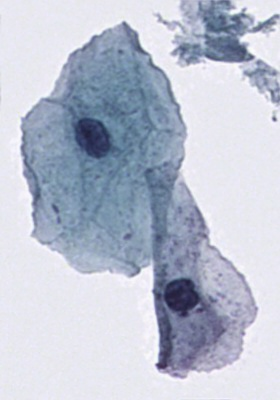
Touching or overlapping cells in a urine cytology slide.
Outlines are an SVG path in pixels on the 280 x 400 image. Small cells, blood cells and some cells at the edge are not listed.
- d="M123 22L102 31L88 44L73 52L64 64L52 94L35 105L24 116L20 152L22 171L32 194V236L60 253L83 274L106 270L124 276H136L152 262L154 247L162 232V221L170 204L172 190L180 179V168L184 162L186 128L166 74L142 48L132 26Z": superficial squamous epithelial cell
- d="M153 170L148 172L146 182L150 197V253L154 268V307L160 332L156 365L161 373L182 380L190 372H211L236 362L242 354L246 328L255 320L258 309L250 286L242 274L211 244L210 231L187 184L177 172Z": superficial squamous epithelial cell
2 superficial squamous cells.